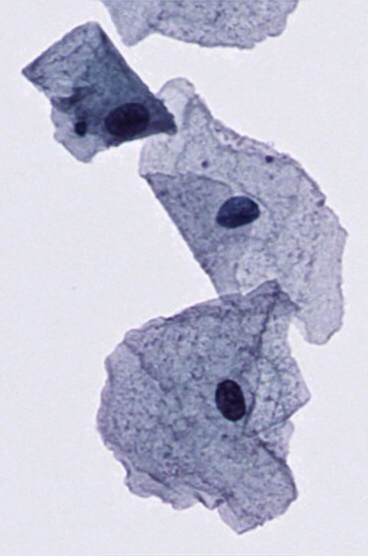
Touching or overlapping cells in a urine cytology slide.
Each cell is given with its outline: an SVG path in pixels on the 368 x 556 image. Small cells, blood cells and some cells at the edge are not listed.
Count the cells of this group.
3 superficial squamous cells.
- d="M96 22H87L74 28L22 71V76L52 102L50 116L55 140L75 159L82 162H90L106 148L157 134H169L176 128V121L165 104L148 90L124 62L104 29Z": superficial squamous cell
- d="M170 80L161 90L160 100L172 106L177 111L178 118L170 129L144 142L140 152L139 174L150 184L152 192L176 224L183 240L225 302L256 318L280 324L295 323L306 341L317 346L326 344L341 328L344 314L342 253L348 234L337 215L327 206L318 184L292 156L281 153L266 142L252 140L236 133L212 116L205 101L188 80Z": superficial squamous cell
- d="M272 282H265L246 294L232 292L221 298L199 302L174 316L154 318L144 326L128 332L104 362L107 380L100 395L96 416L100 438L125 469V483L132 494L142 498H159L176 510H186L199 504L211 508L220 514L229 527L240 534L280 516L298 495L286 455L294 430L291 416L307 404L310 392L288 344L289 328L296 313L294 304L288 294Z": superficial squamous cell